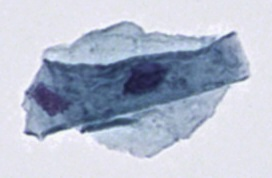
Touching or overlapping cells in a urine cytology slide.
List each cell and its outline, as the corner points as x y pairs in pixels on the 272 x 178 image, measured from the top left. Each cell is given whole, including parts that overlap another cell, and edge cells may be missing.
Superficial squamous cell at [43 51 42 64 53 83 54 109 58 117 105 148 145 161 156 158 182 140 190 140 206 121 217 114 217 105 239 75 236 56 224 41 219 40 217 34 194 37 165 34 160 31 146 32 141 24 132 20 124 20 105 29 93 29 72 43 52 44]
Superficial squamous cell at [249 58 238 32 234 31 199 49 133 56 109 65 82 65 45 59 24 92 25 99 21 103 26 114 24 134 42 142 52 135 72 131 86 124 161 105 175 104 192 96 242 84 251 76]
2 superficial squamous cells.